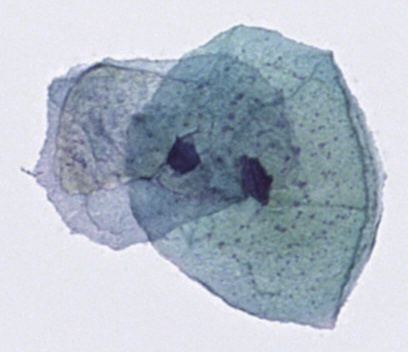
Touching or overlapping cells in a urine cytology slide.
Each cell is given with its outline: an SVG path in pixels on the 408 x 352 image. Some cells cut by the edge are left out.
1. Superficial squamous cell: d="M289 110L257 69L237 58L212 60L199 50L191 51L176 62H154L145 58L122 62L106 58L90 66H74L67 75L50 82L48 132L34 177L71 231L108 248L123 250L146 240L160 239L182 224L236 208L260 210L292 196L302 177L304 159Z"
2. Superficial squamous cell: d="M234 26L179 59L158 84L150 102L133 120L124 140V163L130 178L126 186L128 206L133 218L147 239L152 241L158 254L232 307L262 320L292 322L318 330H330L334 328L338 312L356 286L374 248L376 230L382 217L384 168L372 134L366 126L362 109L346 86V80L330 51L294 42L268 28Z"
2 superficial squamous cells.